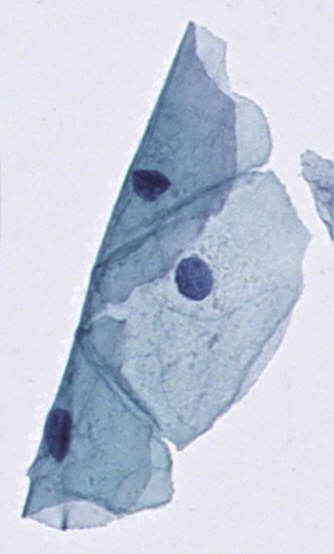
ThinPrep urine specimen, Pap stain; focal planes merged into one sharp picture.
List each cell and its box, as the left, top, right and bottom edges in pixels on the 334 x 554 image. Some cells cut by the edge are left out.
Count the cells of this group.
Cells identified: 3 superficial squamous cells.
- left=93, top=23, right=273, bottom=301: superficial squamous cell
- left=69, top=169, right=311, bottom=449: superficial squamous cell
- left=24, top=316, right=180, bottom=532: superficial squamous cell